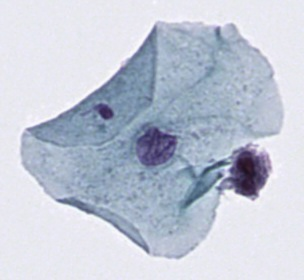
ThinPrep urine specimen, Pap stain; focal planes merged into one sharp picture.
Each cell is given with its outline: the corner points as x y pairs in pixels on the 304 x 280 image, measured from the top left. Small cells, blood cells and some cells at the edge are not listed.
- [236 24 212 26 198 22 156 22 144 46 115 73 110 82 82 100 76 108 50 122 25 129 20 141 24 168 54 199 108 220 150 255 182 258 192 252 204 240 214 224 216 210 222 198 222 182 227 161 231 160 238 166 245 166 253 161 255 155 252 143 255 140 277 135 284 122 284 107 274 80 274 70 263 53 242 38]: superficial squamous epithelial cell
- [248 144 234 150 230 160 230 184 238 194 254 200 268 181 272 172 272 161 266 151 254 144]: urothelial cell
In this view: 1 superficial squamous cell and 1 urothelial cell.